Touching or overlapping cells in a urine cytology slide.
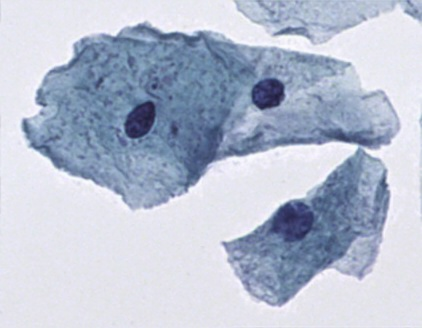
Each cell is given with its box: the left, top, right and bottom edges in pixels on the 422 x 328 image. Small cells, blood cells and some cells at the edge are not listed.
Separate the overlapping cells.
Cells identified: 3 superficial squamous cells.
Superficial squamous epithelial cell at left=120, top=38, right=401, bottom=183
Superficial squamous epithelial cell at left=21, top=22, right=251, bottom=210
Superficial squamous epithelial cell at left=225, top=152, right=389, bottom=306